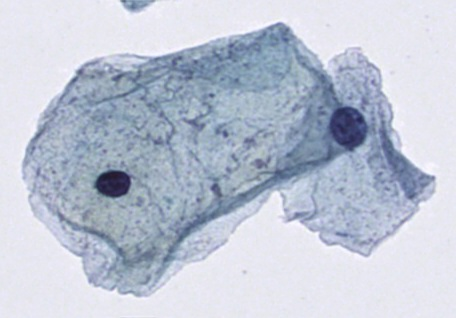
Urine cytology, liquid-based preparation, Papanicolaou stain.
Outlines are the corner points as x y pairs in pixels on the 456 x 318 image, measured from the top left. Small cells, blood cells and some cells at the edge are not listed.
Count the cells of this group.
2 superficial squamous cells.
Superficial squamous cell at [354 46 345 55 332 60 329 69 311 92 304 117 291 132 280 154 275 180 284 197 285 223 302 221 307 228 319 234 321 241 329 247 341 246 368 258 403 229 430 200 437 180 406 158 402 140 393 132 394 110 383 92 382 72 368 62 368 57 360 47]
Superficial squamous cell at [292 29 275 24 240 38 220 38 201 48 183 49 157 58 116 56 95 59 80 68 68 86 50 102 22 155 21 166 28 188 31 212 67 249 81 256 81 272 89 285 105 290 115 289 118 295 132 295 137 300 143 300 182 267 198 263 212 255 226 242 235 228 262 206 272 192 287 191 298 179 330 165 360 143 362 135 339 103 323 63]